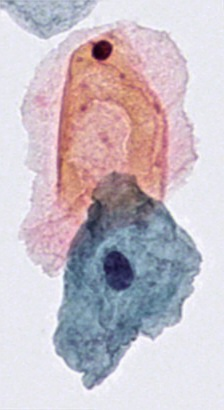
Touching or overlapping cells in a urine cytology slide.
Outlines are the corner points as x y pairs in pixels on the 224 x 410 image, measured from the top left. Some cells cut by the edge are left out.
- [163 31 141 27 131 21 119 21 95 33 80 31 50 51 37 65 20 109 22 122 28 133 26 162 36 177 32 186 30 211 20 225 19 235 26 245 29 257 46 275 58 275 70 261 90 258 110 236 138 224 154 204 185 182 196 166 196 135 184 109 188 65 172 37]: superficial squamous epithelial cell
- [126 173 111 176 98 189 86 223 70 247 64 271 64 298 58 310 54 348 67 366 81 374 84 387 94 389 111 374 128 347 140 335 154 339 163 329 180 321 184 301 194 291 194 280 202 265 202 257 192 237 174 221 161 202 148 197 142 187]: superficial squamous epithelial cell
2 superficial squamous cells.